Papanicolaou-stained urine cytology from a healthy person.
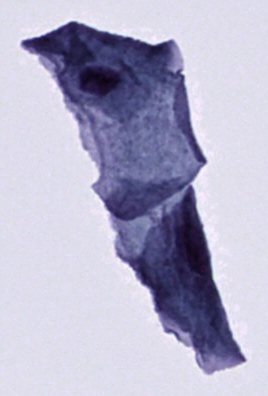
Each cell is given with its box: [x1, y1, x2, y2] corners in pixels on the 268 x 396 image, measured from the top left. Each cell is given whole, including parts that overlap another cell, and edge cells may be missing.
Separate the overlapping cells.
In this view: 2 superficial squamous cells.
Superficial squamous cells: [22, 22, 206, 218]; [96, 180, 246, 374]